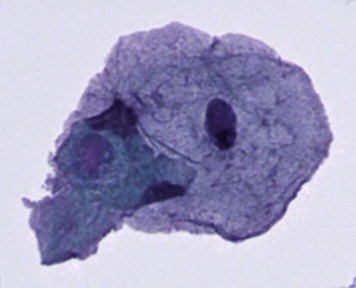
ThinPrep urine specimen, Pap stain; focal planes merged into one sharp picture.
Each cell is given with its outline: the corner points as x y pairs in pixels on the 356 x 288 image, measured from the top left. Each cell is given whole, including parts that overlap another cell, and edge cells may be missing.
- [121 37 110 50 105 68 93 78 80 100 81 114 94 127 107 132 116 141 124 156 124 167 102 192 104 202 125 215 131 227 143 232 214 234 230 242 242 242 264 234 281 219 291 199 310 180 330 150 332 130 308 74 298 65 282 60 269 45 244 34 230 32 216 38 186 24 172 22 160 28 133 32]: superficial squamous epithelial cell
- [72 113 64 132 56 140 56 150 50 158 52 173 46 180 48 190 56 196 67 192 92 194 115 210 130 212 140 202 142 190 152 178 154 154 140 134 131 112 125 106 113 104 93 116 80 112]: superficial squamous epithelial cell
- [132 197 111 187 82 185 34 198 28 206 26 220 38 240 41 265 53 267 62 261 81 259 100 252 107 237 121 228 134 213 135 202]: superficial squamous epithelial cell
3 superficial squamous cells.